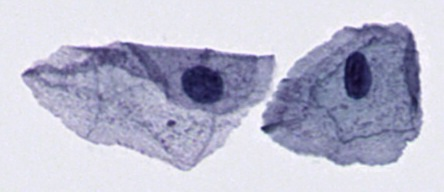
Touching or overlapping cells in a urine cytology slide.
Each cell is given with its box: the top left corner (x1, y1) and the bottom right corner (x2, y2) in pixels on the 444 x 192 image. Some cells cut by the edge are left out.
Superficial squamous cells: x1=260, y1=22, x2=424, y2=166; x1=22, y1=42, x2=276, y2=170
2 superficial squamous cells.